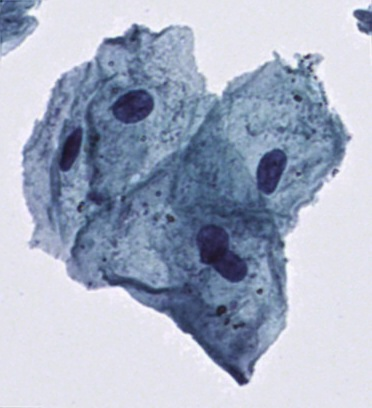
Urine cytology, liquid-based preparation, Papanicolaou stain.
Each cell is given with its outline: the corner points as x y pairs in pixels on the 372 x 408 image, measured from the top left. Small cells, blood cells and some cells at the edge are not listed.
1. Superficial squamous epithelial cell: [186 26 169 26 161 32 154 32 138 24 121 36 106 38 98 48 94 60 68 70 55 83 48 110 38 120 24 150 24 197 34 220 34 232 30 240 33 248 43 250 69 264 98 255 115 242 139 215 172 201 174 186 186 164 188 150 201 134 214 139 220 137 220 100 209 92 206 80 199 73 194 57 194 32]
2. Superficial squamous epithelial cell: [311 68 294 68 282 59 274 58 254 72 234 78 224 88 222 97 192 142 164 168 170 209 186 228 204 238 217 230 265 238 282 238 295 229 300 210 318 198 325 182 337 173 350 140 348 130 326 98 320 78]
3. Superficial squamous epithelial cell: [214 120 196 136 186 150 162 162 146 180 132 188 118 209 89 223 77 239 66 268 69 275 88 288 120 286 143 305 166 314 181 330 190 334 218 366 245 386 254 375 258 358 274 344 286 327 286 255 282 238 270 216 254 202 250 180 229 150 220 126]
3 superficial squamous cells.